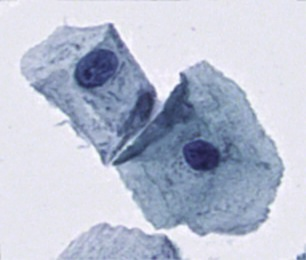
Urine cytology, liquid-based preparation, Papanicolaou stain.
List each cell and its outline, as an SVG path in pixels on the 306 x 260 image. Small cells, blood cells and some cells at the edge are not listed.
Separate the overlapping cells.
Cells identified: 2 superficial squamous cells.
Superficial squamous cell at d="M59 27L45 41L23 54L19 64L21 73L39 94L63 110L78 135L96 147L106 165L115 166L129 150V144L160 114L159 98L113 24H99L89 28Z"
Superficial squamous cell at d="M197 62L184 71L180 84L171 92L162 112L130 147L120 153L114 166L152 227L168 230L183 224L199 236H247L263 226L269 218L270 206L283 177L282 160L273 140L261 128L243 90L209 63Z"